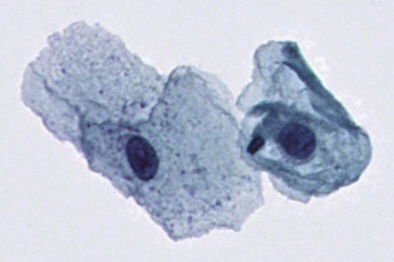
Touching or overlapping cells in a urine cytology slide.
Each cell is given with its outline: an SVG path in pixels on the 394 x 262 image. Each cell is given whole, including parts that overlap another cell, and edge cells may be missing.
1. Superficial squamous cell: d="M81 20L58 31L43 46L27 70L19 91V99L47 129L69 141L91 163L101 168L126 200L134 201L178 169L185 146L183 115L166 77L156 72L144 57L111 33L100 21Z"
2. Superficial squamous cell: d="M269 41L254 52L251 79L237 98V109L243 113L239 145L245 159L254 168L268 174L278 192L291 200L307 203L327 197L358 180L371 162V139L349 117L339 101L320 84L302 57L297 43Z"
3. Superficial squamous cell: d="M190 65H181L166 76L156 103L141 125L117 119H87L80 124L71 142L85 156L93 171L111 179L122 194L133 197L171 239L178 241L203 236L213 229H239L263 203L261 154L267 135L261 118L242 119L232 95L220 78Z"
In this view: 3 superficial squamous cells.